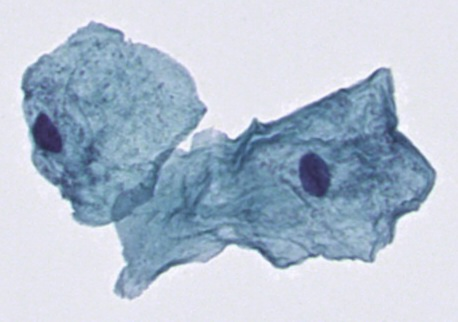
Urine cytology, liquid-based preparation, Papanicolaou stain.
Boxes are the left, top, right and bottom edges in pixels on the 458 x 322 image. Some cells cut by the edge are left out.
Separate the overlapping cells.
In this view: 3 superficial squamous cells.
- left=21, top=23, right=205, bottom=227: superficial squamous epithelial cell
- left=201, top=67, right=436, bottom=269: superficial squamous epithelial cell
- left=112, top=129, right=274, bottom=300: superficial squamous epithelial cell